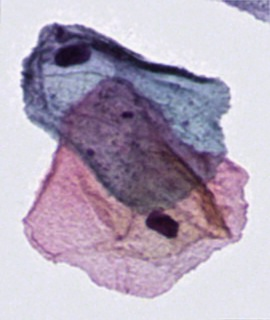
Urine cytology, liquid-based preparation, Papanicolaou stain.
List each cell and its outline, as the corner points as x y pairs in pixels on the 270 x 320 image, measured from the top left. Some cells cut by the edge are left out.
1. Superficial squamous epithelial cell: [42 28 39 40 23 63 21 72 25 114 32 123 74 153 109 194 137 212 150 212 155 208 176 204 213 176 224 160 227 150 220 120 231 104 231 92 223 81 194 74 179 66 148 62 137 52 87 26 48 24]
2. Superficial squamous epithelial cell: [111 78 75 106 71 115 74 131 60 142 51 156 32 206 23 219 23 230 28 243 47 261 80 268 99 287 139 298 157 298 172 289 187 272 195 270 207 258 241 239 249 210 245 198 249 176 243 167 225 156 197 151 190 147 146 95 123 78]
2 superficial squamous cells.